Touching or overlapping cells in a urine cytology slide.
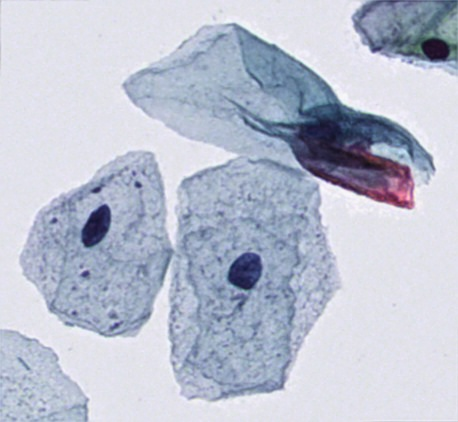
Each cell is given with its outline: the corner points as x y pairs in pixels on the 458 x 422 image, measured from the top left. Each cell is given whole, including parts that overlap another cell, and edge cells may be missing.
1. Superficial squamous epithelial cell: [351 17 351 23 360 39 375 55 402 59 415 65 439 67 447 73 456 72 456 1 369 1 359 5]
2. Superficial squamous epithelial cell: [123 83 123 89 130 100 149 117 165 123 168 128 188 139 219 146 254 163 289 165 295 161 305 167 305 161 312 150 336 136 345 107 340 104 333 89 307 65 277 45 245 31 235 23 203 26 171 55 133 73]
3. Superficial squamous epithelial cell: [145 149 117 157 99 169 89 183 63 193 43 207 21 251 19 264 26 278 41 291 51 313 71 327 90 329 106 337 133 337 140 332 153 311 155 298 171 259 171 243 167 233 163 177 155 155]
4. Superficial squamous epithelial cell: [299 167 269 160 253 161 242 157 199 170 184 179 178 187 177 233 167 282 167 332 171 345 169 359 173 375 187 399 224 401 233 397 279 391 289 377 289 371 307 333 316 324 330 298 341 287 337 261 331 253 319 215 321 191 317 182]
Cells identified: 4 superficial squamous cells.